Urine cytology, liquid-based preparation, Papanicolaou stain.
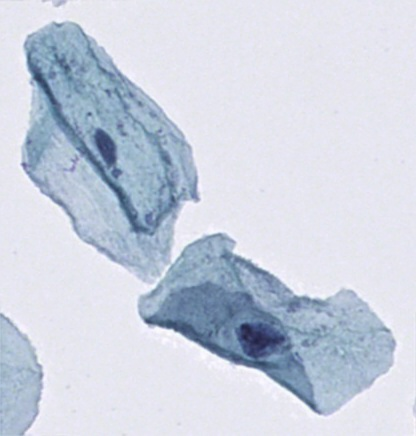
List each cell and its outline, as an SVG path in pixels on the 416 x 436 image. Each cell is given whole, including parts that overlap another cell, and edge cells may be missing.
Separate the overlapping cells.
In this view: 2 superficial squamous cells.
- d="M52 22L30 34L24 45L28 70L32 76L30 130L22 148V167L45 195L63 207L80 238L129 269L142 282L152 284L159 279L172 258L174 228L180 210L186 202H196L198 199V178L191 148L179 129L157 104L120 73L110 56L74 22Z": superficial squamous cell
- d="M138 300L140 318L148 326L174 330L224 360L257 368L302 398L320 414L336 412L388 371L394 361L396 341L391 332L353 291L342 290L324 300L296 296L274 274L238 255L230 236L221 232L204 236L180 252L158 286L142 294Z": superficial squamous cell